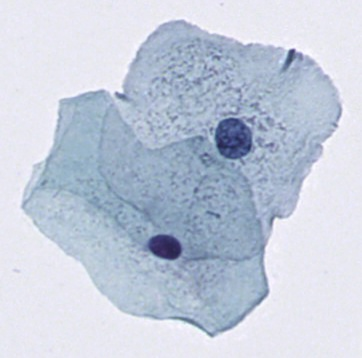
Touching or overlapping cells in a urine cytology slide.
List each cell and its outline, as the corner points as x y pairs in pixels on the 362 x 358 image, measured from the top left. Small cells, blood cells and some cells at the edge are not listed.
Superficial squamous cell at [171 21 157 27 141 45 127 72 122 91 112 99 104 113 99 143 101 175 109 188 140 216 161 244 192 257 244 259 263 249 275 220 288 217 294 212 299 189 309 169 322 155 324 140 339 124 343 112 337 87 320 66 299 51 257 43 243 45 231 37 209 33 187 21]
Superficial squamous cell at [63 99 59 104 59 120 52 151 45 161 34 167 23 195 23 209 33 223 65 252 80 260 98 290 107 295 121 311 151 319 187 321 207 335 219 335 246 318 267 297 269 291 263 253 273 228 273 219 258 209 250 185 238 166 211 141 201 137 185 137 158 147 144 145 137 139 135 131 125 120 118 100 106 91 92 91]
Cells identified: 2 superficial squamous cells.